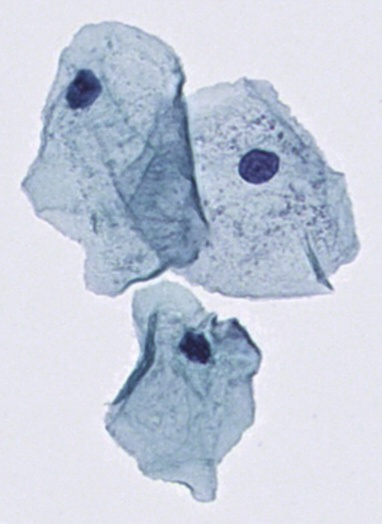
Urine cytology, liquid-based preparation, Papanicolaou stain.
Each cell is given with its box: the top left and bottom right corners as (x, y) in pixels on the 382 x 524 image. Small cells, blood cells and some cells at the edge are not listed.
Superficial squamous epithelial cell at (21, 22), (209, 296)
Superficial squamous epithelial cell at (125, 78), (361, 300)
Superficial squamous epithelial cell at (105, 280), (261, 504)
Cells identified: 3 superficial squamous cells.